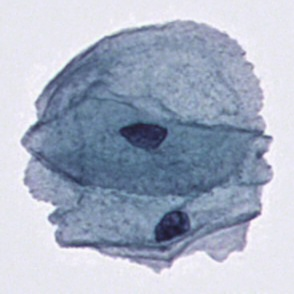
ThinPrep urine specimen, Pap stain; focal planes merged into one sharp picture.
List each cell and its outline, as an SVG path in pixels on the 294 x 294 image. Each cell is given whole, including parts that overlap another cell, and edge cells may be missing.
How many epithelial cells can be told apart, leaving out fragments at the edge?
In this view: 2 superficial squamous cells.
1. Superficial squamous epithelial cell: d="M263 91L242 47L211 26L179 19L160 25L133 27L101 38L71 59L65 69L53 77L35 103L39 121L24 135L21 143L39 163L73 185L102 187L152 197H194L224 183L243 178L252 162L269 147L261 117Z"
2. Superficial squamous epithelial cell: d="M23 175V182L35 199L48 201L54 205L55 209L49 213V224L55 231V243L63 249H96L107 257L131 260L156 273H163L180 258L197 251H207L221 263L230 254L245 247L247 229L263 211V189L273 177V169L261 158L271 147V141L266 135H252L231 127H213L185 120L147 105L101 99L90 103L83 114L88 144L87 150L77 155L34 157L29 161Z"